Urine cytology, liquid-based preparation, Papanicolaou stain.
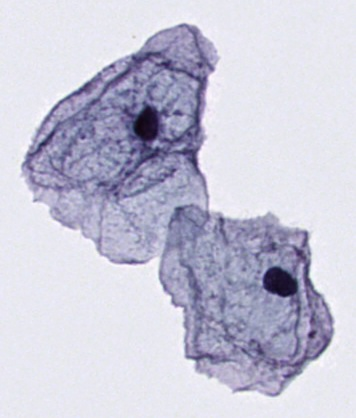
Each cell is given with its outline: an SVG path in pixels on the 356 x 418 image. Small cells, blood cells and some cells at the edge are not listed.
Superficial squamous cell at d="M187 23L158 31L136 53L108 64L78 91L64 97L44 117L24 157L22 177L32 197L48 205L55 220L66 227L81 231L96 243L98 251L105 258L116 263L137 265L151 261L168 249H177L196 239L208 221V191L196 156L206 137L202 127V115L206 107V85L210 73L216 69L218 51L194 25Z"
Superficial squamous cell at d="M184 207L170 223L158 264V277L165 293L174 305L184 311V352L194 361V367L200 375L218 379L234 391H258L269 397H276L302 373L310 361L326 351L334 335L331 309L310 283V239L304 230L284 226L272 213L253 219H231L205 207Z"
Cells identified: 2 superficial squamous cells.